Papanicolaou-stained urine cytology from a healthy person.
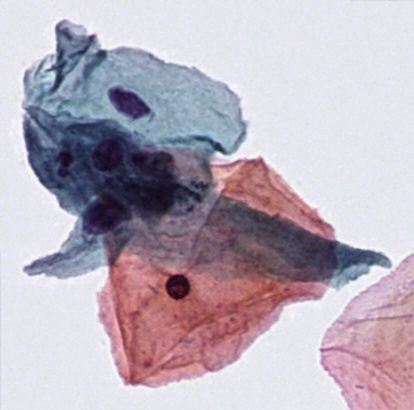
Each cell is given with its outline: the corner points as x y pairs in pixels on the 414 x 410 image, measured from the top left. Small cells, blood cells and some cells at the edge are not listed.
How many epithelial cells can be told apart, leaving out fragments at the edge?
4 superficial squamous cells.
Superficial squamous epithelial cell at [61 21 57 27 56 50 26 71 25 107 47 133 82 156 96 178 97 190 117 195 132 181 151 183 163 192 167 208 175 195 183 189 206 191 212 188 210 168 214 156 233 154 247 137 241 102 235 93 219 81 203 75 198 69 165 63 148 51 133 47 115 47 105 51 98 40 71 21]
Superficial squamous epithelial cell at [21 111 18 117 18 132 25 162 86 231 99 236 112 234 157 242 163 239 164 234 175 232 191 218 197 204 195 191 172 155 153 139 131 132 105 118 53 110 33 102]
Superficial squamous epithelial cell at [223 200 216 193 184 184 168 176 149 171 127 172 87 205 57 250 41 261 25 264 20 274 26 277 79 280 87 274 134 273 179 265 197 251 217 226 224 208]
Superficial squamous epithelial cell at [322 243 292 224 267 217 229 195 218 195 215 192 164 217 128 219 113 228 103 237 108 276 105 286 97 293 97 310 100 323 109 336 111 356 121 381 126 385 162 387 195 379 237 361 244 350 280 318 287 304 313 301 325 295 327 285 324 280 325 255]